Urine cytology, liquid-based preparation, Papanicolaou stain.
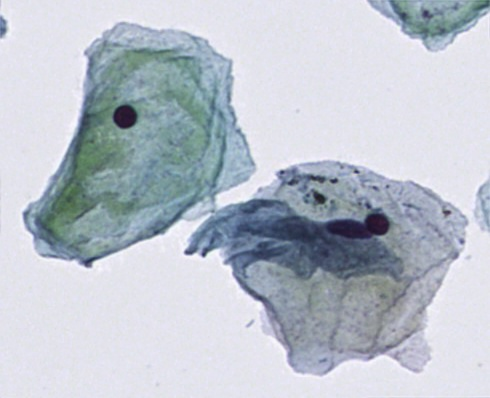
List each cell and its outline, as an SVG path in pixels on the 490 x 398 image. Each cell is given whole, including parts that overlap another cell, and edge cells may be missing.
- d="M228 58L213 51L207 42L195 35L176 29H145L133 23L117 24L87 49L83 106L75 137L42 198L23 211L25 229L35 238V250L39 255L71 259L83 265H91L93 261L136 242L163 235L183 217H200L213 211V198L216 193L238 186L254 174L255 165L249 153L247 139L237 125L235 111L231 106L233 71Z": superficial squamous epithelial cell
- d="M188 243L187 251L191 255L203 254L212 249L220 250L223 263L231 269L237 282L262 305L263 329L284 346L287 361L296 372L321 377L345 361H371L379 355L393 357L405 369L418 373L431 358L429 343L423 336V329L427 324V309L439 291L448 268L465 247L467 218L444 199L417 183L385 179L363 167L347 163L322 161L285 169L273 185L261 189L251 200L238 205H227L209 217Z": superficial squamous epithelial cell
2 superficial squamous cells.